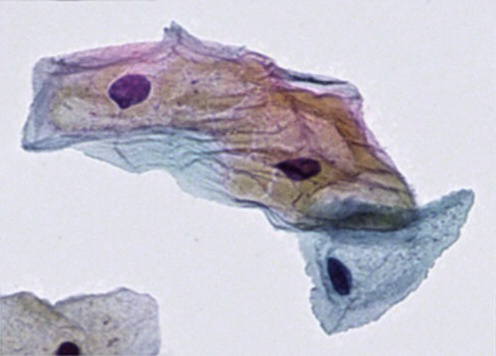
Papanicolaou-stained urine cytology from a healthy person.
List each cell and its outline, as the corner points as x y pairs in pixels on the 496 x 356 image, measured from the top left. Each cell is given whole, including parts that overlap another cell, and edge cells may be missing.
Superficial squamous cell at [308 137 302 114 278 64 250 51 244 44 215 44 201 41 172 20 169 28 165 27 165 40 163 42 134 42 40 56 33 64 31 106 19 135 19 144 43 154 70 147 86 158 95 159 116 170 127 173 155 173 179 170 193 159 209 154 243 155 249 152 275 152 291 155 305 147]
Superficial squamous cell at [170 104 172 129 167 142 169 173 180 188 198 199 217 201 231 207 257 209 267 215 272 228 308 235 390 232 418 218 415 197 408 179 368 128 362 95 348 83 314 72 293 72 272 64 257 54 246 53 227 61 216 62 200 71]
Superficial squamous cell at [473 192 458 191 422 208 411 204 379 204 361 198 342 198 311 212 296 230 300 234 298 244 304 257 304 268 312 284 310 308 323 330 328 334 342 334 373 323 409 297 427 278 439 257 452 248 460 237 474 203]
3 superficial squamous cells.